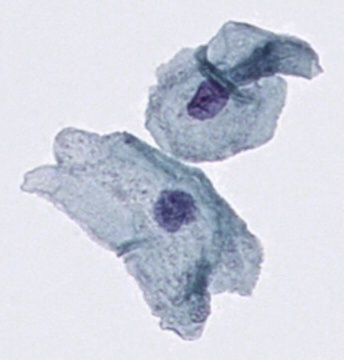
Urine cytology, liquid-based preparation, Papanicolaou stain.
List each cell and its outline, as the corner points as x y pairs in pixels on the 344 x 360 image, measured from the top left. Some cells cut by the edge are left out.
- [315 49 291 33 270 33 227 19 208 44 196 48 182 48 174 57 158 65 155 70 156 83 149 89 146 124 165 151 183 160 215 163 230 156 248 153 274 137 277 124 285 111 289 84 283 76 289 75 296 79 315 80 320 76]: superficial squamous cell
- [64 129 54 140 53 164 26 172 22 178 23 191 46 199 75 219 94 242 118 254 124 262 124 268 142 288 144 298 163 328 186 340 198 340 210 316 213 294 232 292 248 296 256 286 264 259 261 242 217 193 202 170 193 168 172 154 155 149 126 132 95 134 78 128]: superficial squamous cell
2 superficial squamous cells.